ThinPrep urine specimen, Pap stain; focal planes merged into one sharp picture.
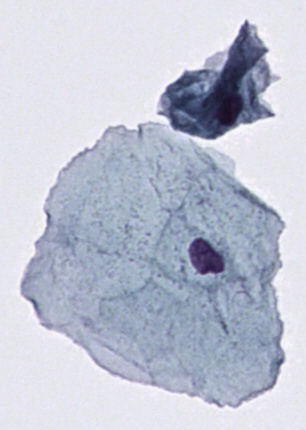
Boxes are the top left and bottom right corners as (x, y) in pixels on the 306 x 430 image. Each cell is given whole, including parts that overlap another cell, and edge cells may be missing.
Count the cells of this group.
2 superficial squamous cells.
Superficial squamous cells: (157, 21), (275, 139); (19, 121), (285, 407)